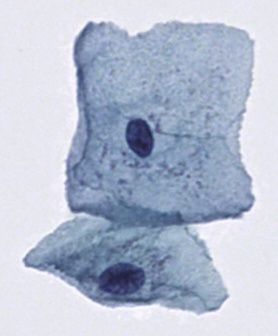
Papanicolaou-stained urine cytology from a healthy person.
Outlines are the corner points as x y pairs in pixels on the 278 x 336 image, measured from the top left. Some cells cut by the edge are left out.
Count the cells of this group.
2 superficial squamous cells.
Superficial squamous cell at [89 22 79 32 73 46 73 58 77 67 79 122 67 158 65 197 70 209 78 214 105 218 119 228 168 228 179 224 205 224 214 220 239 218 250 211 255 199 251 178 241 160 239 132 253 79 255 47 251 38 238 28 213 22 165 22 136 36 128 35 111 22]
Superficial squamous cell at [23 260 30 268 59 277 88 298 110 308 159 304 171 310 210 314 222 306 229 294 213 265 207 244 193 227 179 215 157 212 134 204 108 202 87 214 73 216 46 235]